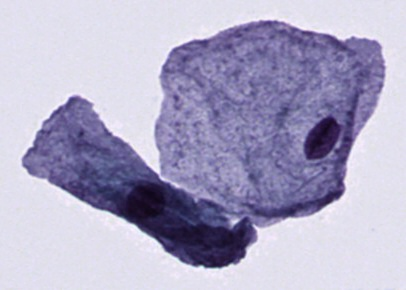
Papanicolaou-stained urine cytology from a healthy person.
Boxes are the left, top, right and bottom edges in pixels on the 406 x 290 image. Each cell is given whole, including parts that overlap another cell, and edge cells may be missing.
1. Superficial squamous cell: left=155, top=21, right=385, bottom=227
2. Superficial squamous cell: left=23, top=95, right=259, bottom=269
2 superficial squamous cells.